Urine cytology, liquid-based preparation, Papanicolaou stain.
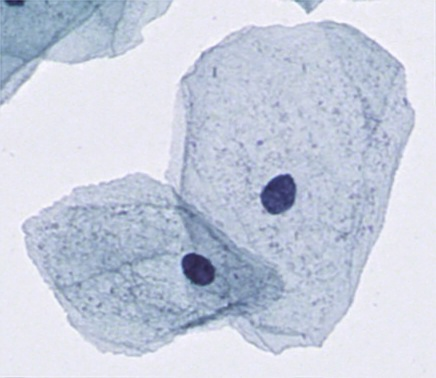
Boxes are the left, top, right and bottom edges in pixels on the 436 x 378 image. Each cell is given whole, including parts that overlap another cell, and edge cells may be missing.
Superficial squamous epithelial cell at left=164, top=21, right=414, bottom=355
Superficial squamous epithelial cell at left=22, top=173, right=284, bottom=357
2 superficial squamous cells.